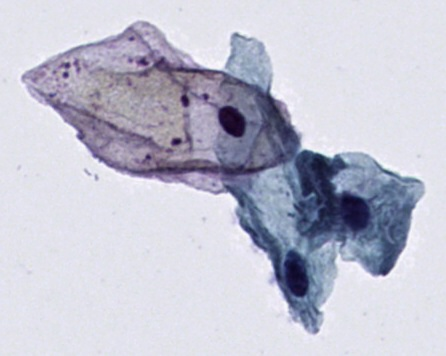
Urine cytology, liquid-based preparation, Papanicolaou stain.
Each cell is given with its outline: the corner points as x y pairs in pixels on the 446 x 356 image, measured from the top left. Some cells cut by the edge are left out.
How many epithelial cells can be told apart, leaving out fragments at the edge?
In this view: 3 superficial squamous cells.
Superficial squamous epithelial cell at [21 79 36 101 52 107 72 125 80 140 95 157 110 168 129 176 179 182 212 194 224 190 236 194 248 179 263 170 293 160 301 149 301 137 291 124 287 106 269 92 273 69 265 46 253 37 234 33 232 36 231 54 226 67 221 72 201 67 185 52 173 48 153 24 137 22 119 35 55 54 25 73]
Superficial squamous epithelial cell at [232 30 225 39 220 67 215 162 236 198 239 221 258 245 276 277 292 319 308 329 321 331 326 303 339 282 340 252 333 223 316 176 302 155 297 137 281 121 276 109 274 57 265 44 256 40 251 33]
Superficial squamous epithelial cell at [300 153 293 162 293 194 305 221 303 240 310 246 333 242 342 259 357 262 375 277 387 276 401 256 409 238 413 211 425 194 425 184 417 178 405 177 385 169 370 155 362 152 341 152 329 158 307 150]